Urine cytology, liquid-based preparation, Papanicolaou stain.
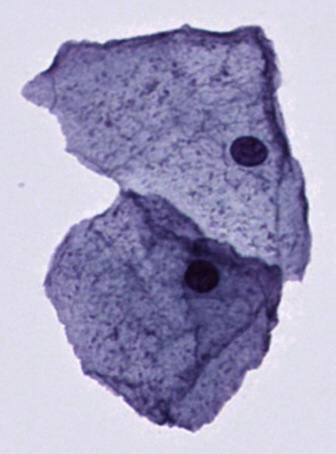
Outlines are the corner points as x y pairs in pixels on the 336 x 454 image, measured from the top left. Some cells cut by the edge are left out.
Superficial squamous cell at [27 84 24 89 27 96 36 104 47 108 59 121 66 137 68 152 90 170 119 184 133 198 142 222 153 233 182 243 196 259 213 263 239 280 285 283 298 281 304 277 312 245 308 225 310 205 306 197 302 169 293 155 284 116 276 99 276 89 282 81 276 51 261 27 242 25 226 33 214 33 186 25 174 31 116 39 103 45 96 45 92 41 66 41 49 68]
Superficial squamous cell at [125 189 104 213 83 220 68 231 50 259 48 273 44 277 44 289 58 313 58 319 64 323 70 347 87 377 124 399 137 412 156 424 198 431 220 413 240 387 245 374 263 363 270 347 271 331 278 325 278 304 284 279 282 273 274 266 261 260 246 259 226 242 205 236 187 216 160 195 136 193]
2 superficial squamous cells.